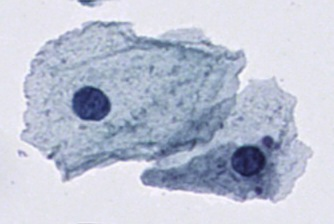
Touching or overlapping cells in a urine cytology slide.
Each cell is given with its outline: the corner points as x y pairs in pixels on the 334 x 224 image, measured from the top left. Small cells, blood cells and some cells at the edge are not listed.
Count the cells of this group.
2 superficial squamous cells.
1. Superficial squamous epithelial cell: [30 64 23 84 27 106 21 136 25 143 35 146 55 163 63 179 73 180 88 170 115 162 153 162 166 156 185 154 210 143 230 116 241 85 239 76 245 68 247 58 241 50 230 50 215 45 198 28 169 30 157 38 141 38 129 23 95 20 48 42]
2. Superficial squamous epithelial cell: [297 101 274 80 259 80 247 84 231 99 213 104 192 117 184 129 160 149 155 162 141 172 140 180 147 186 172 192 217 194 237 202 285 200 313 158 312 150 299 138 294 115]